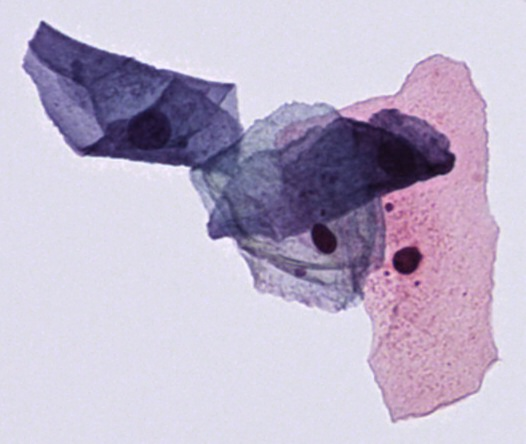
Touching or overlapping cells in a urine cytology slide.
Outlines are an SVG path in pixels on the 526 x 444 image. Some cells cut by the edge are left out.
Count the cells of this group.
In this view: 4 superficial squamous cells.
- d="M37 23L35 33L26 46L23 70L35 84L44 115L60 132L70 152L83 157L173 164L188 169L235 174L240 161L244 131L240 122L236 85L189 77L148 65L129 55L99 51L81 44L50 24Z": superficial squamous cell
- d="M450 141L429 124L408 117L397 109L374 112L364 124L345 117H336L322 130L312 127L285 148L260 149L245 158L237 166L211 209L209 233L214 238L223 235H266L276 241L313 233L358 207L411 188L420 182L449 176L456 166V161L448 150Z": superficial squamous cell
- d="M292 101L279 106L265 118L256 117L236 141L194 164L191 173L201 202L210 216L228 233L241 254L253 291L327 312H341L349 307H357L365 294L370 275L375 269L384 266L385 262L384 209L379 193L376 147L372 136L366 130L345 121L338 107L323 101L303 106Z": superficial squamous cell
- d="M440 53H432L414 65L396 92L359 100L335 112L291 123L281 128L276 137L279 147L277 165L281 173V190L291 201L300 236L314 249L334 259L364 289L375 333L370 366L395 423L416 422L452 405L476 387L487 368L498 358L491 298L495 284V263L500 247L501 224L492 215L487 183L488 104L474 87L467 63Z": superficial squamous cell